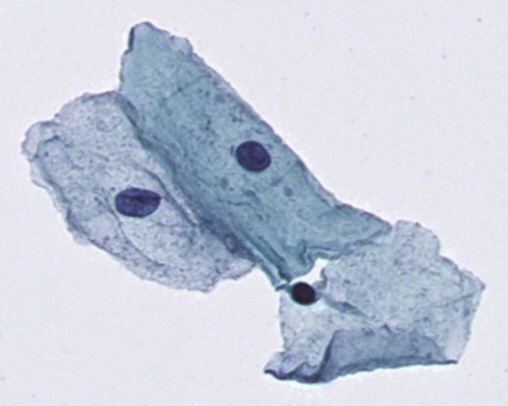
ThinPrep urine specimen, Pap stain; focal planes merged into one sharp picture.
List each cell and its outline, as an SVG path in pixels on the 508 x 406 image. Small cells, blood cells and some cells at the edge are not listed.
1. Superficial squamous cell: d="M131 29L128 47L120 61L118 97L122 112L134 129L138 141L168 175L178 197L211 235L234 249L248 251L277 287H284L289 280L311 270L316 259H338L388 235L390 225L386 221L342 203L322 186L302 159L218 73L196 55L184 37L167 33L147 22Z"
2. Superficial squamous cell: d="M26 132L22 141V153L30 163L32 183L49 192L69 231L80 245L104 250L141 279L156 281L172 289L202 293L214 291L225 279H242L258 265V255L231 209L184 159L171 134L150 123L122 91L84 93L63 106L53 120L40 121Z"
3. Superficial squamous cell: d="M484 285L478 277L460 269L453 260L440 255V244L432 232L414 221H398L384 237L351 247L326 265L315 286L300 281L288 289L280 305L282 350L268 361L264 372L268 377L318 385L342 375L366 373L376 369L454 365L459 361L470 338L472 319L484 292Z"
Cells identified: 3 superficial squamous cells.